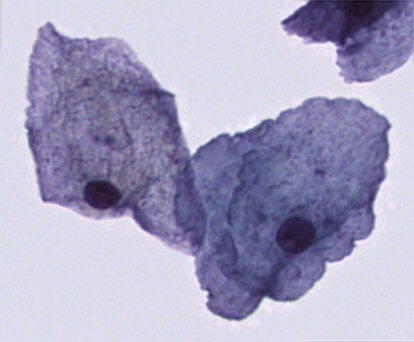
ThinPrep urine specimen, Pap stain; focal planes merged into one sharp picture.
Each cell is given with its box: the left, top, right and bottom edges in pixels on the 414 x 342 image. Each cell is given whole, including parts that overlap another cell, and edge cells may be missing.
Superficial squamous cell at left=302, top=1, right=413, bottom=83
Superficial squamous cell at left=25, top=23, right=205, bottom=255
Superficial squamous cell at left=177, top=97, right=391, bottom=319
In this view: 3 superficial squamous cells.